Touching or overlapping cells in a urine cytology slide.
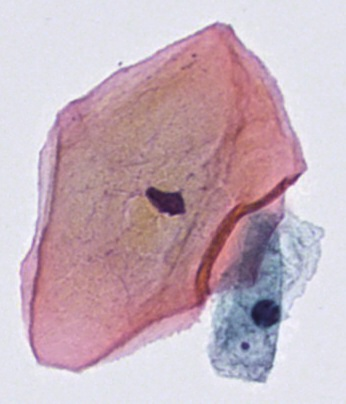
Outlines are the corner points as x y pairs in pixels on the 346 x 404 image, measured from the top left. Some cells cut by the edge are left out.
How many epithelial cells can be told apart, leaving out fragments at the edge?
2 superficial squamous cells.
Superficial squamous cell at [224 22 210 24 195 34 169 44 151 57 117 71 63 107 54 120 39 152 39 214 33 233 33 244 21 260 19 268 23 321 29 345 40 365 83 372 93 366 128 356 149 342 185 329 200 318 209 298 239 286 270 249 275 228 285 211 285 192 302 177 307 163 285 110 279 85 264 63 246 48 233 29]
Superficial squamous cell at [281 198 271 198 262 204 232 213 211 238 199 270 199 281 204 291 210 296 219 294 213 308 213 330 207 353 212 368 221 378 243 382 266 381 275 362 279 330 285 316 317 272 325 229 289 214]